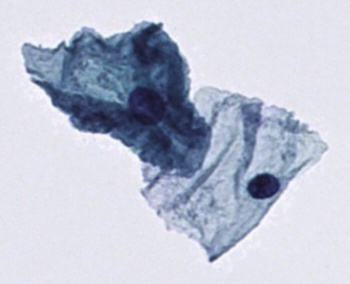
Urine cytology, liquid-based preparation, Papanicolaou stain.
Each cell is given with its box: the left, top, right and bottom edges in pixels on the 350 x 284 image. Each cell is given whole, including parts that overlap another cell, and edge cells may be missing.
Superficial squamous epithelial cell at left=21, top=22, right=213, bottom=180
Superficial squamous epithelial cell at left=143, top=86, right=327, bottom=260
In this view: 2 superficial squamous cells.